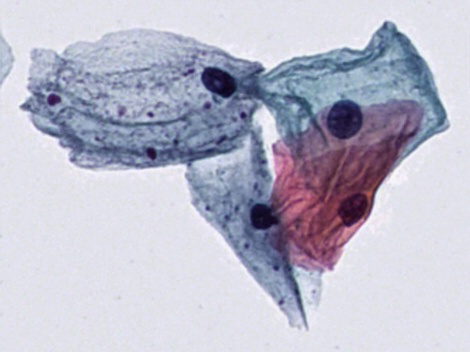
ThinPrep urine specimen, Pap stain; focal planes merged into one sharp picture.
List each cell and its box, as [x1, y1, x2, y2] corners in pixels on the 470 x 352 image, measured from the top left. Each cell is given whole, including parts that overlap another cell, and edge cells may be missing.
Superficial squamous cells: [21, 29, 265, 170]; [261, 22, 449, 202]; [268, 101, 424, 275]; [174, 102, 320, 331]
4 superficial squamous cells.